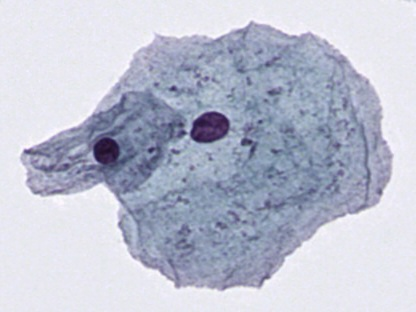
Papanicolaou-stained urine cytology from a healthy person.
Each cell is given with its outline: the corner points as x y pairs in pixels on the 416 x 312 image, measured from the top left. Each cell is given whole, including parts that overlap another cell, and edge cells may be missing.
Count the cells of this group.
Cells identified: 2 superficial squamous cells.
- [318 35 306 32 290 36 254 22 244 29 218 38 200 34 184 38 157 36 134 54 130 67 112 92 112 109 100 147 106 165 106 186 120 202 118 226 129 253 141 265 158 271 180 288 256 288 267 281 280 268 288 254 308 240 322 224 347 214 358 214 378 204 392 174 392 152 382 138 380 100 367 79 355 71 333 45]: superficial squamous epithelial cell
- [180 116 172 107 150 93 126 90 118 86 97 105 85 123 63 130 24 150 20 162 26 166 28 172 26 184 36 195 55 196 84 192 104 182 117 197 124 198 145 185 162 166 170 145 182 136 184 126]: superficial squamous epithelial cell